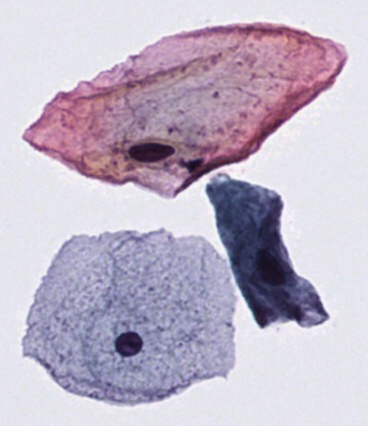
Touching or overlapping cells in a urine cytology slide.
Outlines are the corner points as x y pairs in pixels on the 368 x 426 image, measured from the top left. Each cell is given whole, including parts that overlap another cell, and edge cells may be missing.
Superficial squamous epithelial cell at [348 51 340 43 278 23 234 23 186 31 162 38 121 64 98 73 92 81 85 81 71 91 58 93 50 99 22 138 38 152 80 175 110 185 134 183 162 198 174 199 198 177 218 167 240 163 257 152 278 127 330 89 348 61]
Superficial squamous epithelial cell at [214 173 206 184 208 199 216 212 216 227 221 243 230 257 236 281 260 327 292 321 301 327 317 327 326 322 328 312 316 289 295 274 284 247 280 227 284 207 281 197 266 187 233 179 225 173]
Superficial squamous epithelial cell at [58 251 28 311 28 329 22 341 22 351 26 357 38 361 59 386 81 397 119 407 135 407 140 403 151 403 178 395 198 381 226 377 236 363 234 317 238 292 227 260 204 237 176 237 166 229 154 229 147 233 122 229 100 235 77 235]
Cells identified: 3 superficial squamous cells.